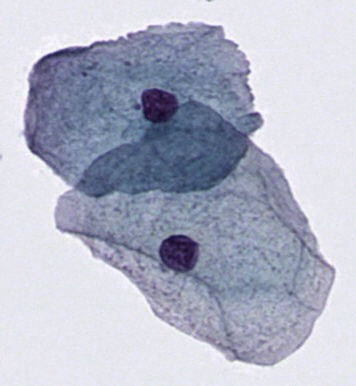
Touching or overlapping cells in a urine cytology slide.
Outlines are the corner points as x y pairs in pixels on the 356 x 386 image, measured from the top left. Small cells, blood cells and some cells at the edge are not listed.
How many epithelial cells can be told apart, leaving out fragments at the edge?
Cells identified: 2 superficial squamous cells.
Superficial squamous epithelial cell at [223 28 205 23 155 25 120 39 96 41 88 47 70 47 42 57 32 67 28 78 30 91 24 111 26 145 34 155 48 163 58 177 93 197 101 197 114 191 140 193 148 189 186 193 204 191 218 185 236 169 249 146 249 135 258 130 264 121 254 110 254 95 248 86 250 63 240 47 226 37]
Superficial squamous epithelial cell at [58 197 54 223 60 231 78 238 94 257 124 273 144 293 156 317 192 338 210 343 230 361 274 365 296 351 308 339 313 325 326 307 328 293 334 285 336 271 321 255 315 235 276 161 252 145 219 116 196 105 184 107 164 124 151 128 137 142 119 147 95 160 84 173 79 186]